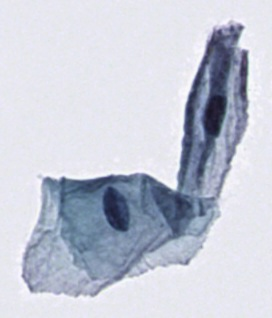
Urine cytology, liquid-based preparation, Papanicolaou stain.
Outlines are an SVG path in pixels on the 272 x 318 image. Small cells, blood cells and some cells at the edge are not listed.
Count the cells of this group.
In this view: 2 superficial squamous cells.
1. Superficial squamous cell: d="M236 21H227L214 28L203 51L199 74L189 91L182 182L177 195L178 218L212 213L220 201L224 179L232 169L235 153L247 134L249 52L238 46L244 28Z"
2. Superficial squamous cell: d="M220 205L212 199H196L178 193L144 173L109 175L86 181L44 177L40 187L42 207L22 257V277L34 293L94 297L108 285L144 274L154 267L188 265L202 249L211 226L218 219Z"